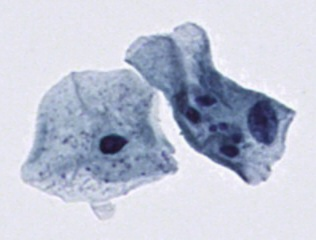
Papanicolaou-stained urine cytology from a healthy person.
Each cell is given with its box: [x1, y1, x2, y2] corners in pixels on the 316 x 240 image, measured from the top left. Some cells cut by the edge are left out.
Superficial squamous cells: [124, 22, 296, 186]; [20, 68, 178, 202]
In this view: 2 superficial squamous cells.